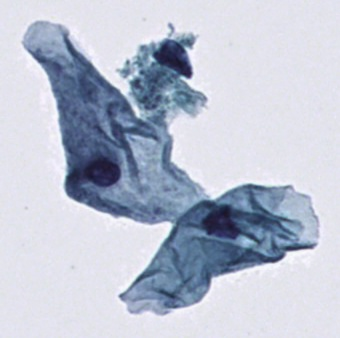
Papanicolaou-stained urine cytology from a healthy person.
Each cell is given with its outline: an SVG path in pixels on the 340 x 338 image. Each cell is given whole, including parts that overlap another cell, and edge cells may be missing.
1. Superficial squamous cell: d="M32 24L22 38V45L44 67L56 99L58 123L66 155V193L79 203L110 217L134 219L140 223H182L207 204L205 190L186 171L173 163L172 138L166 125L155 119L139 118L122 93L111 86L83 56L68 27L46 21Z"
2. Superficial squamous cell: d="M310 197L288 185H241L230 189L214 201H201L177 221L150 265L123 293L122 302L127 310L135 315H166L198 302L207 294L216 275L276 263L292 251L314 248L320 235V223Z"
In this view: 2 superficial squamous cells.